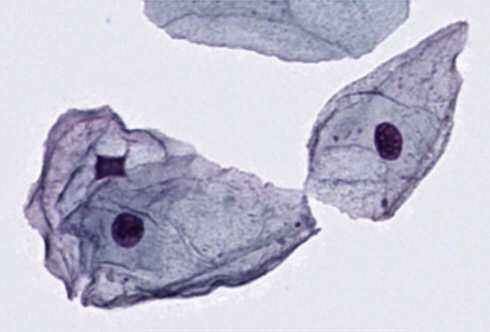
Touching or overlapping cells in a urine cytology slide.
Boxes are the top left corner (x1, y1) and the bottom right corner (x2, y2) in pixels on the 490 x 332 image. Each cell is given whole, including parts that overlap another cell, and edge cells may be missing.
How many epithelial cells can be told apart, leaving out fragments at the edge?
Cells identified: 3 superficial squamous cells.
Superficial squamous epithelial cell at x1=303, y1=20, x2=469, y2=222
Superficial squamous epithelial cell at x1=23, y1=106, x2=197, y2=300
Superficial squamous epithelial cell at x1=49, y1=150, x2=318, y2=310